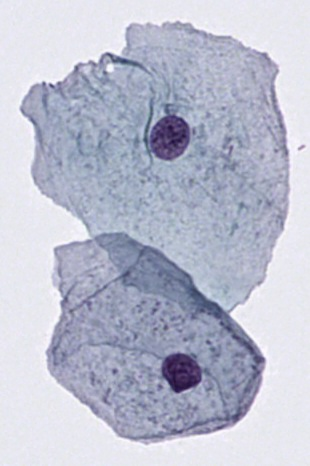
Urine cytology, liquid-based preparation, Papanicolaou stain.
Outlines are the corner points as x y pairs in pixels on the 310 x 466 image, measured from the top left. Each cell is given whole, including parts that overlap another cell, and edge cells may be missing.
- [129 25 125 35 127 45 121 54 106 53 95 63 78 65 59 84 37 83 25 95 21 112 35 127 35 157 31 167 33 181 49 199 83 221 122 276 138 288 181 303 190 311 229 311 245 302 254 288 264 280 289 211 287 133 275 96 275 79 279 68 273 59 263 52 248 49 232 37 211 35 182 21 171 21 158 27 150 23]: superficial squamous epithelial cell
- [59 246 55 251 53 283 61 293 61 319 47 349 47 368 61 386 101 417 118 436 139 443 162 443 176 437 209 435 217 430 229 429 249 411 261 388 266 361 250 336 226 312 205 299 194 288 187 273 161 252 139 245 135 239 121 233 109 233 97 239]: superficial squamous epithelial cell
Cells identified: 2 superficial squamous cells.